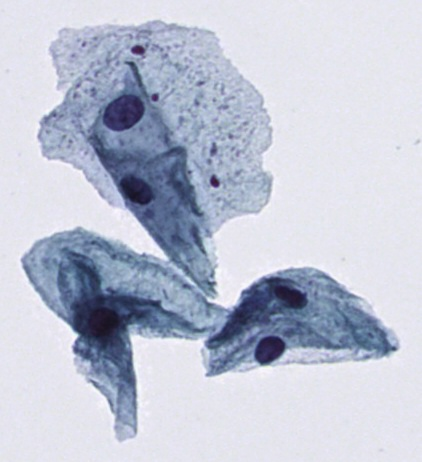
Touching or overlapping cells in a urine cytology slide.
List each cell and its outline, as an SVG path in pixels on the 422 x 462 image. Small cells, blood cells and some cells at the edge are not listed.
- d="M61 30L50 42L48 51L56 64L55 81L62 91V98L40 122L42 156L65 161L82 171L109 206L119 210L138 211L150 217L168 238L178 243L205 239L233 216L260 214L273 187V176L263 169L264 156L274 141L270 112L263 105V94L224 57L222 44L214 32L206 28H178L165 22L142 23L129 28L74 27Z": superficial squamous cell
- d="M131 65L126 70L125 81L119 93L106 103L93 121L88 143L130 212L160 246L168 263L181 269L204 296L217 299L219 291L214 279L219 260L214 237L199 209L196 191L188 179L186 151L172 137L163 112L149 97L141 72L136 65Z": superficial squamous cell
- d="M66 229L28 249L22 256L19 268L65 326L77 331L73 351L75 365L84 381L109 405L114 441L119 444L129 443L136 437L138 415L129 334L139 332L162 338L204 340L221 332L226 321L236 312L216 306L200 288L161 262L148 260L125 245L103 239L83 229Z": superficial squamous cell
- d="M399 341L392 330L377 319L363 297L349 292L323 271L313 267H291L265 275L243 291L227 324L207 340L203 348V369L208 376L218 377L223 373L252 371L265 365L361 363L395 353L399 348Z": superficial squamous cell
4 superficial squamous cells.